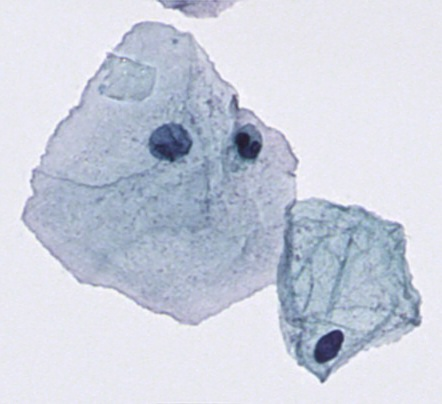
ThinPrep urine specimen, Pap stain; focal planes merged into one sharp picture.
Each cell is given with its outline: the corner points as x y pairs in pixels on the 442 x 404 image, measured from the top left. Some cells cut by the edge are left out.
- [142 22 127 32 115 50 106 57 86 86 80 103 56 127 47 141 43 158 31 175 32 192 21 218 42 245 81 283 112 288 151 312 166 314 181 324 195 326 208 317 219 314 233 303 255 294 275 280 289 240 291 213 297 198 295 173 299 168 299 161 283 134 261 124 255 112 240 107 236 90 221 80 203 48 189 32 183 32 169 24]: superficial squamous epithelial cell
- [310 198 295 202 287 214 283 256 277 271 279 328 293 360 315 378 324 381 357 353 395 343 419 327 423 318 421 295 413 285 405 255 407 238 399 222 384 220 360 206 339 206 322 198]: superficial squamous epithelial cell
2 superficial squamous cells.